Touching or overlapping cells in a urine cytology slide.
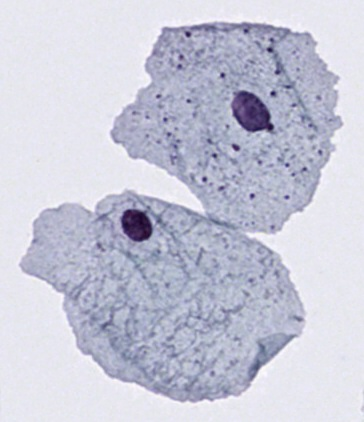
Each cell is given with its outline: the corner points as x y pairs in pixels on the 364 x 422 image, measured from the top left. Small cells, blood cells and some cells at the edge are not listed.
1. Superficial squamous cell: [164 27 144 65 152 83 137 92 134 101 115 118 110 131 111 139 122 145 132 159 150 162 182 181 216 222 244 233 280 231 292 213 309 204 320 182 320 171 334 151 332 136 342 127 342 120 334 111 338 100 338 77 319 58 314 37 308 33 297 33 284 27 262 23 220 21]
2. Superficial squamous cell: [39 214 32 228 32 243 22 257 20 266 24 272 39 277 63 293 64 311 75 333 77 347 82 353 91 356 112 379 142 385 152 393 177 401 213 401 242 395 257 372 304 330 304 305 278 255 262 242 233 227 216 223 196 210 138 195 133 191 122 191 104 198 93 211 76 203 64 203]
2 superficial squamous cells.